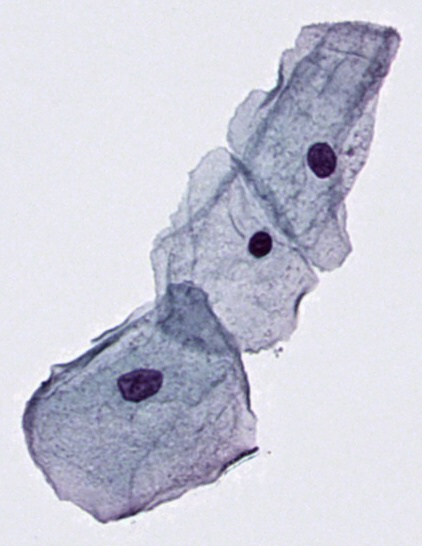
Touching or overlapping cells in a urine cytology slide.
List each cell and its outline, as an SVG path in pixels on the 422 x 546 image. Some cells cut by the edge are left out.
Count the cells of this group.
Cells identified: 3 superficial squamous cells.
1. Superficial squamous epithelial cell: d="M377 23L343 21L315 23L302 28L294 50L283 55L285 73L278 88L272 93L257 91L250 94L238 107L227 129V145L233 153L238 173L269 213L273 225L289 239L311 267L321 271L337 269L351 253V243L345 229V198L369 157L379 91L401 45V37L396 30Z"
2. Superficial squamous epithelial cell: d="M210 150L194 168L180 207L172 215L167 229L153 241L149 259L157 299L147 310L153 322L170 340L190 351L207 355H224L239 351L256 353L291 337L298 325L301 301L317 287L319 278L313 259L302 243L294 217L275 190L261 177L251 161L239 157L226 147Z"
3. Superficial squamous epithelial cell: d="M191 283L181 281L161 289L151 305L135 309L125 323L101 334L80 358L70 363L55 365L49 379L33 393L23 412L21 424L29 454L54 493L60 499L75 503L99 523H112L151 510L161 503L175 501L199 485L213 483L230 467L257 453V417L249 406V383L241 359V347L213 311L206 293Z"